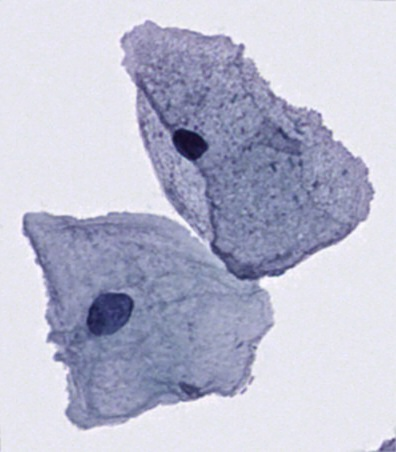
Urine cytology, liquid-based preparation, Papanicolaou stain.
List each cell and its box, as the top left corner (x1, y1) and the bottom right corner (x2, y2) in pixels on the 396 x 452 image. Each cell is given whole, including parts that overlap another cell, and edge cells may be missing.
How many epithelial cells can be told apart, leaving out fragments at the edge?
Cells identified: 2 superficial squamous cells.
Superficial squamous cells: x1=120, y1=22, x2=374, y2=280; x1=22, y1=212, x2=274, y2=430